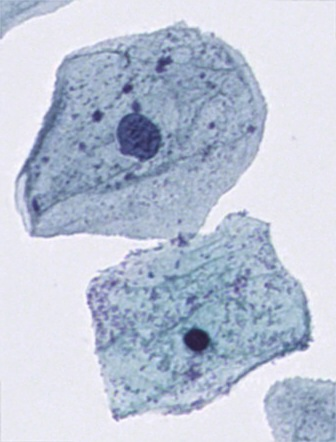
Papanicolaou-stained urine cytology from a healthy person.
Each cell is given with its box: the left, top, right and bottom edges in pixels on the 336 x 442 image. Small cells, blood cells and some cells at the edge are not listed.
Superficial squamous cells: left=14, top=23, right=267, bottom=245; left=86, top=213, right=314, bottom=421
2 superficial squamous cells.